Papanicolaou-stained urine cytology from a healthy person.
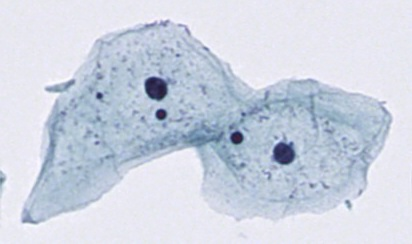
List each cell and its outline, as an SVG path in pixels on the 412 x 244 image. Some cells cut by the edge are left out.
Superficial squamous cell at d="M260 94L243 83L226 63L216 58L197 41L189 29L178 22L159 20L110 32L96 41L86 62L59 90L58 100L44 124L42 169L24 205L23 221L39 224L58 214L78 211L97 201L132 168L171 152L198 148L220 140L242 117L259 108Z"
Superficial squamous cell at d="M392 114L377 100L324 86L310 78H292L253 92L232 118L224 124L209 126L198 134L196 148L202 163L203 198L216 212L238 220H282L292 214H322L340 202L354 200L366 188L368 166L382 150L391 126Z"
2 superficial squamous cells.